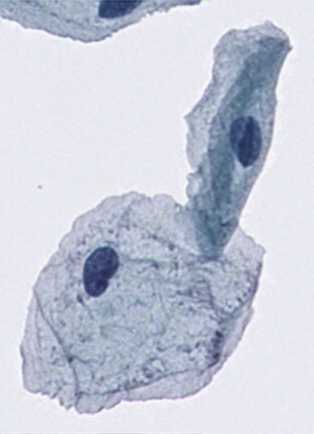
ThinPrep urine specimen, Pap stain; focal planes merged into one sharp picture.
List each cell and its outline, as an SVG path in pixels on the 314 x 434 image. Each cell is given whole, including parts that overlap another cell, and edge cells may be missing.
1. Superficial squamous cell: d="M271 21H264L249 29H232L220 38L213 53L211 83L200 101L185 117L187 158L191 165L187 181V213L195 229L197 253L206 259L218 256L238 228L245 201L264 167L271 147L277 109V81L283 62L291 51L289 37Z"
2. Superficial squamous cell: d="M235 217L222 224L216 211L209 215L206 209H185L172 202L167 194H157L149 198L132 190L119 197L103 199L77 215L71 229L60 239L58 252L45 262L30 298L22 343L24 390L56 399L62 407L81 413L99 411L113 403L180 399L201 390L236 347L254 314L253 301L264 252L256 243L254 235L243 231Z"
In this view: 2 superficial squamous cells.